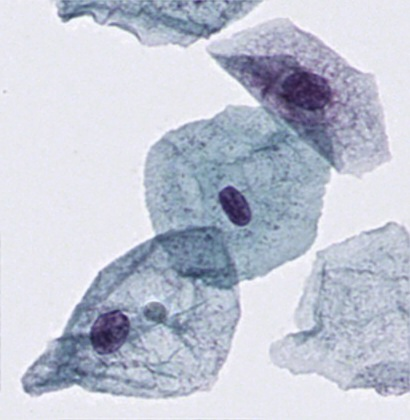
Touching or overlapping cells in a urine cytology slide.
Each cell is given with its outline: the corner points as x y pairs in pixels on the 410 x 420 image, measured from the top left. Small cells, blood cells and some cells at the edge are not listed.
1. Superficial squamous epithelial cell: [209 45 209 56 229 76 233 76 265 109 319 152 336 171 362 176 391 160 383 108 379 103 374 78 349 66 320 39 309 32 301 31 291 20 271 19]
2. Superficial squamous epithelial cell: [324 124 298 124 285 114 270 108 233 104 222 109 213 118 190 122 156 141 147 153 143 168 145 204 157 236 155 241 171 264 181 274 209 286 230 288 241 280 264 276 283 262 303 256 315 242 317 224 323 212 325 190 335 167 333 161 337 153 337 143]
3. Superficial squamous epithelial cell: [223 234 208 226 172 228 160 233 155 240 137 245 105 266 73 311 63 334 49 340 45 352 23 374 23 390 31 396 39 396 79 386 87 392 131 398 184 398 189 394 211 390 227 361 235 328 241 316 241 294 238 290 241 276]
3 superficial squamous cells.